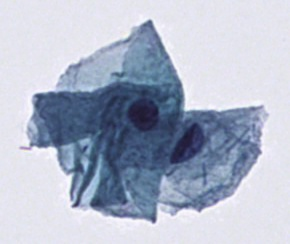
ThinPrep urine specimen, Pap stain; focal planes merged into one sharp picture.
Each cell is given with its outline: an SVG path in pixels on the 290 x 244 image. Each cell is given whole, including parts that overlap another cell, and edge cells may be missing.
1. Superficial squamous cell: d="M145 22L131 32L126 40L109 44L87 59L68 67L59 79L56 92L33 94V112L27 124V140L31 146L55 148L57 150L58 162L71 180L69 203L73 207L90 206L101 214L116 218H139L155 222L161 179L173 160L175 144L181 132L185 94L153 22Z"
2. Superficial squamous cell: d="M268 114L262 105L168 115L145 112L134 118L118 137L119 159L133 186L172 217L186 209L200 214L204 209L234 195L244 177L252 170L260 157L261 136Z"
2 superficial squamous cells.